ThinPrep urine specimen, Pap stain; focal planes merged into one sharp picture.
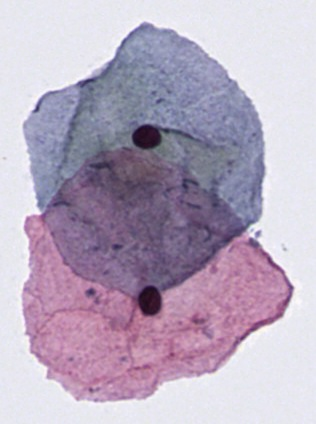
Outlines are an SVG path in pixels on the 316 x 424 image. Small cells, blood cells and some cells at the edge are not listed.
1. Superficial squamous cell: d="M148 23L138 26L121 44L113 60L95 71L90 78L42 96L34 112L24 122V138L28 146L30 171L40 212L49 224L62 256L78 274L133 296L146 290H163L181 282L208 264L225 245L255 223L262 214V182L266 172L260 118L254 105L238 84L197 44L173 30Z"
2. Superficial squamous cell: d="M159 151L122 146L98 155L62 186L43 213L34 214L24 222L30 241V274L22 290V309L32 355L46 366L49 378L66 388L72 397L81 401L145 400L164 382L212 374L227 363L236 348L249 335L283 317L294 296V286L284 270L257 241L245 234L239 217L218 196L195 181L178 162Z"
2 superficial squamous cells.